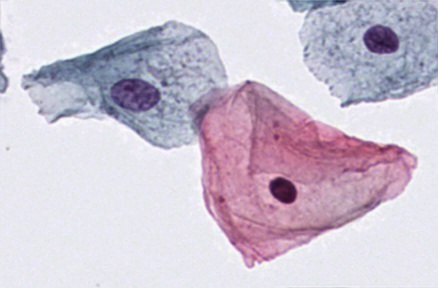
Papanicolaou-stained urine cytology from a healthy person.
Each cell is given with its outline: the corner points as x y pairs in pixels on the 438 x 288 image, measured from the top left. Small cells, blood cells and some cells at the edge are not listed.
- [230 92 227 73 211 38 201 30 175 20 136 32 93 54 83 54 47 64 26 74 21 81 21 88 47 122 63 118 108 116 137 132 147 143 164 150 187 146 197 140 224 109]: superficial squamous epithelial cell
- [194 110 193 122 201 148 203 202 207 212 213 216 230 243 240 251 245 264 251 268 277 259 297 246 308 244 323 232 347 226 383 202 389 202 405 190 417 167 414 154 395 144 371 142 351 136 341 129 318 121 269 87 257 82 247 81 231 88 211 91]: superficial squamous epithelial cell
2 superficial squamous cells.